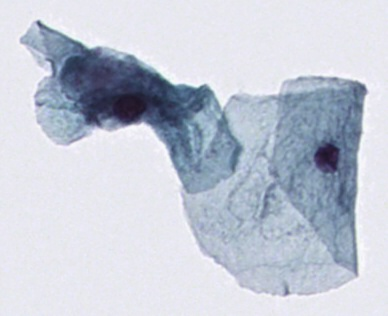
Urine cytology, liquid-based preparation, Papanicolaou stain.
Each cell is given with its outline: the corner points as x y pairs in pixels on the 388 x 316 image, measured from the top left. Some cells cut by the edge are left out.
Superficial squamous epithelial cell at [18 37 18 42 43 70 46 93 60 104 104 105 117 98 125 86 127 71 117 54 111 50 73 38 44 20 33 20]
Superficial squamous epithelial cell at [40 82 35 94 36 120 56 144 72 144 95 128 116 130 147 123 165 144 184 190 207 190 234 172 240 158 238 140 227 127 220 102 210 87 172 84 138 58 114 48 86 48 63 63 54 76]
Superficial squamous epithelial cell at [362 83 327 76 301 76 285 81 277 96 254 96 240 92 230 97 222 108 215 132 197 160 181 174 185 216 200 250 227 269 242 288 273 296 313 296 344 285 358 276 356 152 360 142 362 108 366 98 366 86]
In this view: 3 superficial squamous cells.